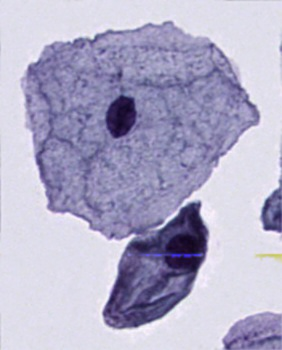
Touching or overlapping cells in a urine cytology slide.
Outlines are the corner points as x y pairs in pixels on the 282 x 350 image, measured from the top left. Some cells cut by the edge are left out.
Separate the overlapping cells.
In this view: 2 superficial squamous cells.
- [169 21 157 25 141 25 127 31 105 31 94 37 81 37 73 41 57 41 44 49 21 80 25 98 25 127 33 138 35 163 47 194 47 206 53 213 71 213 81 217 88 226 110 239 125 239 127 235 145 233 162 224 207 181 240 134 258 124 261 119 260 111 251 103 239 81 237 67 207 37 188 35]: superficial squamous epithelial cell
- [200 202 189 202 163 227 132 238 123 252 115 285 103 308 103 321 112 329 136 329 145 323 159 320 191 293 209 251 209 230 201 215]: superficial squamous epithelial cell